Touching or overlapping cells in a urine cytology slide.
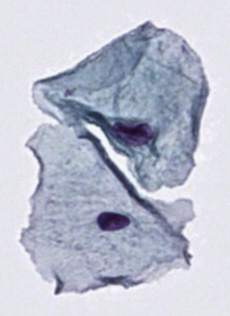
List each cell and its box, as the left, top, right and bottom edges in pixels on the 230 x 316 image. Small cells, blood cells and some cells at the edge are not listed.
1. Superficial squamous epithelial cell: left=31, top=22, right=209, bottom=192
2. Superficial squamous epithelial cell: left=19, top=122, right=195, bottom=294
In this view: 2 superficial squamous cells.